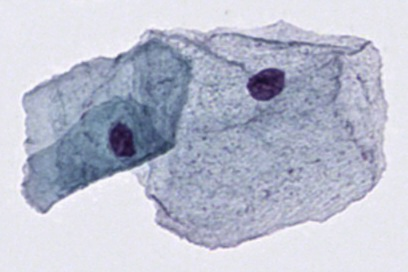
Urine cytology, liquid-based preparation, Papanicolaou stain.
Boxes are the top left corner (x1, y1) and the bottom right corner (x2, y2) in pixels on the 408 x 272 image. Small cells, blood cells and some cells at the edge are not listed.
Superficial squamous cells: x1=22, y1=30, x2=190, y2=214; x1=118, y1=22, x2=388, y2=250
Cells identified: 2 superficial squamous cells.